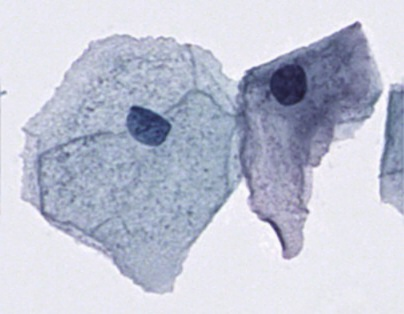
ThinPrep urine specimen, Pap stain; focal planes merged into one sharp picture.
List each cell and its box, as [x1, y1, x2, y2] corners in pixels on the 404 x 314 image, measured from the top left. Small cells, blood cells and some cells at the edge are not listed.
Superficial squamous cells: [20, 35, 255, 295]; [236, 21, 382, 259]
Cells identified: 2 superficial squamous cells.